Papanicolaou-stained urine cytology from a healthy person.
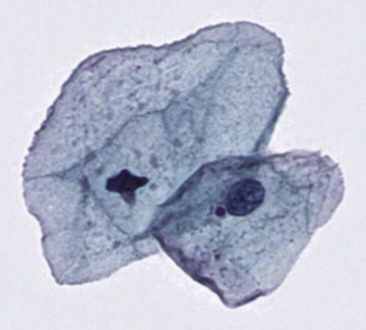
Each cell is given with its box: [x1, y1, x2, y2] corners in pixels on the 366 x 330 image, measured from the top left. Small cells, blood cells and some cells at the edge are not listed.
Superficial squamous cells: [23, 21, 289, 285]; [151, 149, 345, 309]
Cells identified: 2 superficial squamous cells.